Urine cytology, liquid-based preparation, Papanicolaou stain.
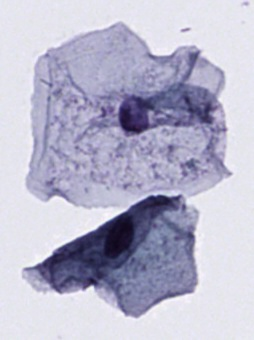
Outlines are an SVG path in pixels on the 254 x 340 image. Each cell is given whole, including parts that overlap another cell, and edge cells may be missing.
1. Superficial squamous epithelial cell: d="M224 73L195 46H183L170 56L151 54L141 38L124 22H117L106 29L79 34L61 47L47 51L38 59L33 72V156L25 180L27 190L40 200L59 196L82 208L118 210L134 208L153 198H186L205 192L231 174L225 166L227 126L225 113L219 103V94L225 86Z"
2. Superficial squamous epithelial cell: d="M199 212L181 197L163 194L148 196L113 220L105 222L95 232L63 245L45 262L25 268L21 275L35 290L71 294L95 288L104 301L117 306L125 315L138 318L171 296L190 294L196 290L199 284L195 261Z"
In this view: 2 superficial squamous cells.